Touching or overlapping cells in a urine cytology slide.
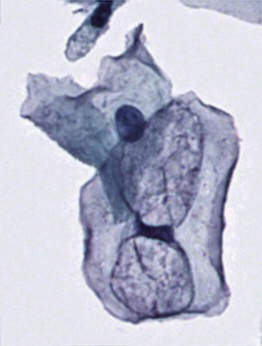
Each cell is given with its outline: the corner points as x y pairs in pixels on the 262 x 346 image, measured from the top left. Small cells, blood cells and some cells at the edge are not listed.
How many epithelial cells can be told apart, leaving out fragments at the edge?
Cells identified: 3 superficial squamous cells.
- [118 2 102 1 96 5 86 22 66 43 65 57 68 60 77 61 89 53 96 40 108 29 111 17 119 6]: superficial squamous epithelial cell
- [142 25 130 32 127 46 122 54 103 57 100 60 99 76 91 89 79 87 69 77 55 79 32 73 27 77 27 97 19 107 19 114 23 119 31 121 69 154 99 170 111 201 121 211 133 211 138 204 143 179 158 161 165 137 175 118 171 81 147 51 145 27]: superficial squamous epithelial cell
- [193 91 187 91 170 100 149 117 137 135 121 141 79 192 79 222 83 229 85 252 83 277 107 313 126 323 144 323 153 319 184 321 193 317 215 317 225 313 230 305 231 289 223 269 221 238 225 226 229 186 239 161 239 134 228 112 206 104]: superficial squamous epithelial cell